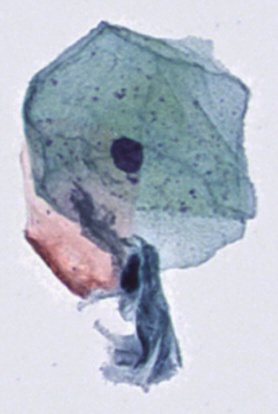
Touching or overlapping cells in a urine cytology slide.
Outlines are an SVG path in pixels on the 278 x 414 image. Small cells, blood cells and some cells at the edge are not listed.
1. Superficial squamous cell: d="M101 22L92 32L62 52L29 83L21 113L27 143L25 165L29 184L35 197L53 215L78 228L88 241L109 255L117 265L125 263L140 248L149 247L155 252L163 267H196L210 260L221 247L241 238L245 225L257 213V197L247 173V157L243 147V121L251 95L249 87L230 74L226 66L216 59L213 45L207 39H159L139 35L131 29L109 22Z"
2. Superficial squamous cell: d="M72 179L75 189L69 193L72 200V209L78 213L79 233L95 246L107 249L110 253L109 282L93 280L89 295L80 300L76 308L84 310L100 301L113 299L117 302L120 317L125 321H133L135 332L131 334L116 335L110 333L98 318L94 320L93 332L109 341V345L104 348L107 365L103 363L99 366V376L107 383L132 386L145 392L154 382L175 375L182 366L170 303L158 282L159 253L137 234L118 237L111 229L114 214L106 207L96 204L87 189Z"
In this view: 2 superficial squamous cells.